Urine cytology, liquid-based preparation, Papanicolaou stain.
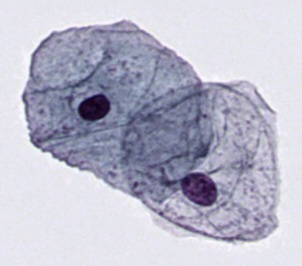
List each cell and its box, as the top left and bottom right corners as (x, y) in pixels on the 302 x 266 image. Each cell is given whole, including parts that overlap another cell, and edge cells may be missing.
- (23, 19), (213, 205): superficial squamous cell
- (119, 81), (281, 243): superficial squamous cell
2 superficial squamous cells.